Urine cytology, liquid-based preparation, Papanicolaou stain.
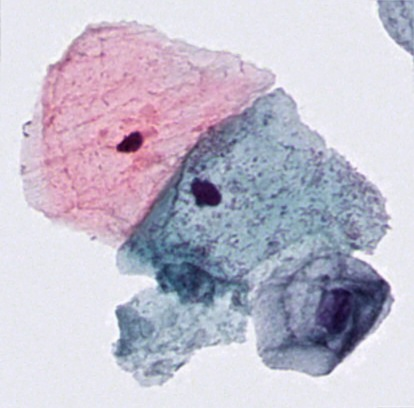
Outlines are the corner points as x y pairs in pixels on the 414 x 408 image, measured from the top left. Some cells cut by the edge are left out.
- [271 70 256 66 237 54 205 50 181 40 169 39 157 28 139 22 124 20 89 24 68 45 60 59 47 68 35 106 35 116 23 128 19 172 25 200 31 208 50 221 83 232 97 242 115 248 123 248 133 243 148 230 164 225 177 207 182 191 212 178 236 147 258 130 259 105 275 86 275 75]: superficial squamous epithelial cell
- [389 218 381 192 344 157 329 149 318 133 304 125 292 97 283 89 276 88 254 101 244 112 219 121 197 140 172 180 155 198 117 250 117 267 126 274 145 274 155 278 161 289 190 302 199 302 224 288 238 288 246 294 254 287 259 290 274 290 286 285 309 262 319 256 345 256 353 250 369 254 387 233]: superficial squamous epithelial cell
- [387 280 363 260 341 252 319 252 281 267 259 286 252 298 251 315 257 334 257 354 271 370 297 370 310 376 327 376 378 329 390 312 393 294]: superficial squamous epithelial cell
- [246 290 236 283 217 278 199 262 188 260 168 264 156 275 157 288 143 290 133 300 116 309 121 328 121 337 113 346 117 364 133 374 140 385 158 386 187 364 199 348 213 344 231 344 245 339 251 311]: superficial squamous epithelial cell
Cells identified: 4 superficial squamous cells.